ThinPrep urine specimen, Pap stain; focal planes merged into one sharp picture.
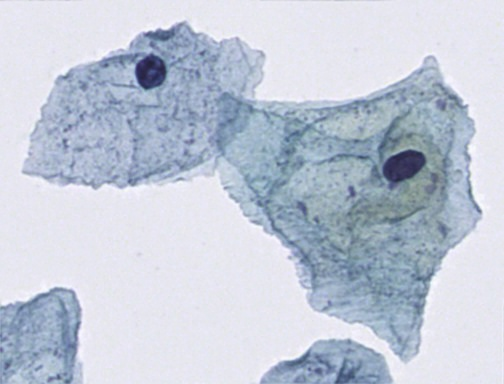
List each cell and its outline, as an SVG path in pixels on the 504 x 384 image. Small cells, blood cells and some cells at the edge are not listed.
Superficial squamous cell at d="M265 56L259 50L244 44L240 38L214 42L210 36L194 31L187 22H178L167 30L143 32L134 38L128 49L115 50L98 62L80 64L55 81L49 98L42 106L40 120L32 132L28 158L22 166V172L58 186L101 188L106 185L131 188L140 184H165L210 176L218 170V160L224 150L248 123L254 94L264 76Z"
Superficial squamous cell at d="M224 100L214 123L212 138L218 150V177L228 196L240 204L247 219L282 242L294 260L298 278L308 294V303L314 310L350 324L368 327L390 346L398 359L410 362L420 348L424 307L432 277L448 251L482 218L470 184L468 146L476 128L459 95L444 82L436 58L426 57L418 70L395 85L369 96L345 102H271L251 98Z"
In this view: 2 superficial squamous cells.